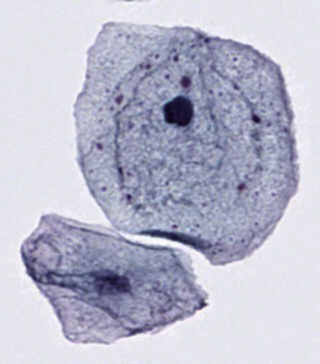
Urine cytology, liquid-based preparation, Papanicolaou stain.
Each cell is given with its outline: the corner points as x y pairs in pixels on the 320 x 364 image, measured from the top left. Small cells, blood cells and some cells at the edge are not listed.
Superficial squamous epithelial cell at [107 23 88 50 84 88 74 104 76 161 88 189 113 227 122 234 152 236 180 242 196 249 206 256 207 261 217 266 244 259 271 234 290 198 296 194 300 180 294 113 282 70 276 62 252 46 214 38 196 28]
Superficial squamous epithelial cell at [20 248 27 273 59 317 64 336 75 344 112 344 121 338 137 334 154 334 175 322 185 320 208 304 206 290 196 281 191 257 178 248 132 242 108 228 91 226 58 214 42 216 36 230]
2 superficial squamous cells.